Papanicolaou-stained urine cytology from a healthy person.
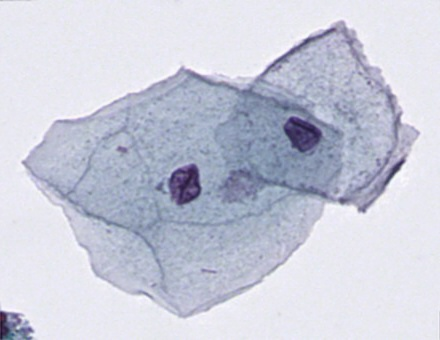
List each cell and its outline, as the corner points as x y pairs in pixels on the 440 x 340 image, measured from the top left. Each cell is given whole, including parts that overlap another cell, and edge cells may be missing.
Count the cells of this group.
In this view: 2 superficial squamous cells.
Superficial squamous cell at [336 22 311 34 274 60 242 95 231 116 218 128 216 138 228 166 238 177 284 186 296 192 318 196 326 202 350 206 364 212 378 200 405 163 412 144 419 137 419 131 402 122 402 108 392 88 386 84 382 72 367 61 359 37 346 23]
Superficial squamous cell at [182 68 166 80 156 82 142 92 128 94 92 115 75 120 57 121 48 128 44 140 28 154 24 166 45 197 64 210 76 239 87 252 92 270 98 277 124 293 152 298 167 311 181 318 189 318 257 285 284 263 308 238 325 204 337 192 344 164 344 152 339 132 296 100 262 87 256 80 200 74]